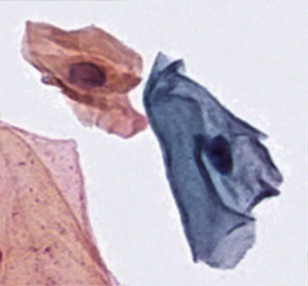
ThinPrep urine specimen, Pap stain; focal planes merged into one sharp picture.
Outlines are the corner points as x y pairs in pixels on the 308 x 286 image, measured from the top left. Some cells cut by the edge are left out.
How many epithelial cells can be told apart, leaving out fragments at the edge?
Cells identified: 2 superficial squamous cells.
1. Superficial squamous cell: [27 23 20 45 22 58 37 70 45 85 55 87 62 93 82 124 119 137 131 137 143 130 143 124 130 103 130 93 139 86 146 70 146 63 139 54 96 26 62 29 42 21]
2. Superficial squamous cell: [161 54 156 57 145 85 144 107 151 127 160 141 168 183 195 261 218 269 230 269 244 257 254 243 256 228 252 212 260 201 278 196 284 180 283 173 272 161 266 147 266 136 261 130 232 115 205 88 188 79 184 73 183 62]